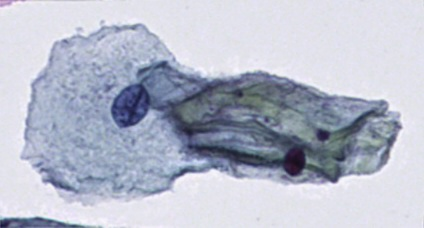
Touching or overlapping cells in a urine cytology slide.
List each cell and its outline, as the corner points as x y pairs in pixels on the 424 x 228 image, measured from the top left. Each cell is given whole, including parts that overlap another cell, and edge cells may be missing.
1. Superficial squamous cell: [229 88 205 80 196 70 180 65 159 37 142 24 106 26 88 36 60 40 52 46 49 62 32 82 22 158 33 165 42 179 54 186 67 202 97 206 110 200 130 202 154 196 170 189 181 175 210 167 208 153 228 120]
2. Superficial squamous cell: [151 80 150 90 157 105 165 113 176 138 190 157 205 168 220 170 228 176 244 180 266 180 276 184 334 184 347 175 374 174 387 162 396 136 402 128 399 116 391 111 384 100 332 96 312 86 259 70 237 76 218 76 195 85 171 87 158 80]
Cells identified: 2 superficial squamous cells.